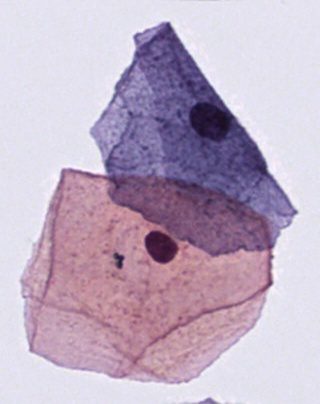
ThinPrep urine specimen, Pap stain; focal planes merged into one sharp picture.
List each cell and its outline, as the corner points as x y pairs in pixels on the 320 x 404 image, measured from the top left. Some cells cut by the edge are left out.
- [134 34 136 48 131 64 120 76 114 96 90 130 90 136 102 154 113 198 119 204 140 212 176 237 215 256 241 250 269 249 279 231 295 218 296 212 283 189 268 173 262 152 215 93 183 46 173 25 162 22 154 28]: superficial squamous cell
- [62 170 57 188 50 198 44 228 20 279 20 290 26 302 24 325 30 351 62 368 100 372 120 380 180 384 194 379 222 352 254 328 264 309 266 294 274 281 272 248 277 229 268 220 217 190 168 176 126 173 106 176 75 168]: superficial squamous cell
Cells identified: 2 superficial squamous cells.